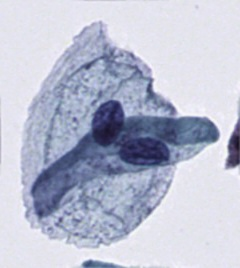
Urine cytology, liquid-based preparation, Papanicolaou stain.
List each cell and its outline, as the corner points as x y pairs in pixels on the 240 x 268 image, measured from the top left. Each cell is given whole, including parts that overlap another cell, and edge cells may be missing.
- [100 20 85 27 60 56 41 84 28 110 22 143 24 203 34 212 47 213 65 193 90 180 122 172 148 170 164 164 176 164 178 161 172 158 168 146 185 128 185 123 203 119 180 117 164 96 154 92 152 72 136 54 114 46 108 37 105 23]: superficial squamous cell
- [217 127 204 118 129 118 115 145 104 148 94 140 87 140 74 152 48 166 34 183 27 186 24 190 26 220 30 226 38 228 48 238 86 250 120 241 160 206 174 180 177 164 217 141 220 136]: superficial squamous cell
In this view: 2 superficial squamous cells.